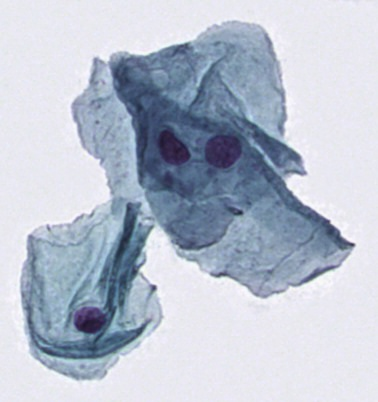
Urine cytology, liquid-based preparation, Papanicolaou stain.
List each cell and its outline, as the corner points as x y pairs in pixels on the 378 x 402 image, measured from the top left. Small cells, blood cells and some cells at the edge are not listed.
Superficial squamous epithelial cell at [221 16 195 29 164 59 159 76 160 104 179 143 216 185 247 200 262 201 270 195 278 181 288 154 284 152 288 96 280 51 271 29 257 19 248 16]
Superficial squamous epithelial cell at [111 52 107 61 109 77 128 116 139 189 154 219 170 241 190 256 189 264 205 275 234 280 254 294 271 299 287 289 305 285 335 271 353 256 358 247 355 240 312 206 294 198 281 188 281 181 295 182 302 178 307 165 298 153 253 125 245 116 224 76 225 64 234 53 231 47 207 42 175 50]
Superficial squamous epithelial cell at [142 203 125 203 114 199 67 224 45 225 27 237 27 259 21 275 25 333 29 338 32 355 45 367 74 379 99 381 123 355 134 351 160 324 163 313 157 288 143 268 145 243 155 225 155 219]
Cells identified: 3 superficial squamous cells.